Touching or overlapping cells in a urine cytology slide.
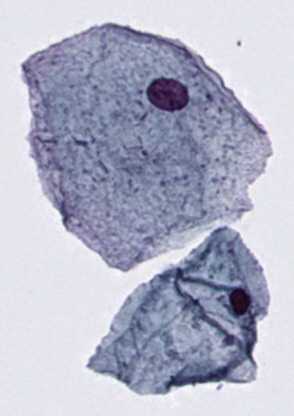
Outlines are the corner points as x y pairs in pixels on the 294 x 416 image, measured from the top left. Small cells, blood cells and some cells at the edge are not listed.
- [110 22 35 52 24 62 21 74 29 90 29 106 33 115 27 142 46 196 58 210 68 231 98 253 111 267 129 270 161 253 188 247 215 226 237 222 253 208 247 189 265 168 273 148 269 133 262 123 247 112 239 98 224 85 221 76 209 68 199 54 175 38 164 38]: superficial squamous epithelial cell
- [238 233 232 228 215 231 203 244 187 254 177 268 157 274 135 288 112 321 110 331 99 342 87 364 88 368 97 374 115 378 142 396 163 396 179 386 219 382 245 384 255 380 257 362 253 357 253 350 259 334 257 324 269 312 269 290 261 264 249 252]: superficial squamous epithelial cell
In this view: 2 superficial squamous cells.